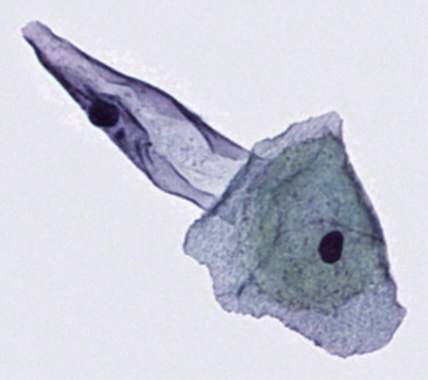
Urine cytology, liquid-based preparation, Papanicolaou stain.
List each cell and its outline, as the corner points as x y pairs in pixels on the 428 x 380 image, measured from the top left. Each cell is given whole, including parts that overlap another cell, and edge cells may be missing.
1. Superficial squamous cell: [25 26 22 32 24 39 37 54 41 65 80 104 92 124 104 132 161 191 190 200 205 212 232 220 233 209 244 197 270 183 273 177 272 168 266 160 218 133 169 94 152 84 124 76 123 73 104 66 58 37 41 22 34 20]
2. Superficial squamous cell: [330 112 292 124 279 137 261 142 251 161 237 175 217 207 191 224 184 235 182 249 208 267 214 298 226 311 256 318 272 316 296 333 306 336 326 352 347 358 376 352 387 345 401 321 406 318 406 310 396 298 396 282 391 274 382 226 368 194 348 160 342 142 342 120 337 114]
2 superficial squamous cells.